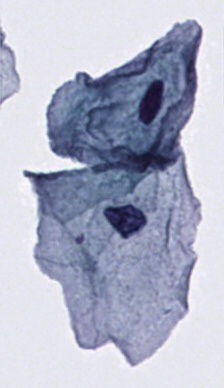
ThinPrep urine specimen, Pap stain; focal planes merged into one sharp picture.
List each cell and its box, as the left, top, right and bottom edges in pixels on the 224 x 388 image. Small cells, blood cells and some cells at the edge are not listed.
Superficial squamous cells: left=46, top=20, right=202, bottom=178; left=26, top=143, right=202, bottom=366
Cells identified: 2 superficial squamous cells.